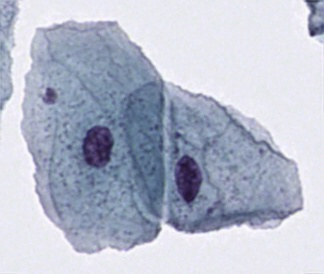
ThinPrep urine specimen, Pap stain; focal planes merged into one sharp picture.
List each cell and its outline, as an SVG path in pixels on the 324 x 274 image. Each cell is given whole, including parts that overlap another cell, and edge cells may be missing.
Superficial squamous cell at d="M129 96L124 107V125L132 152L136 187L144 206L158 219L184 233H207L242 225L254 229H272L303 208L304 197L297 165L281 154L266 129L250 117L226 105H220L216 99L207 95L192 93L176 85L162 83L158 79L144 83Z"
Superficial squamous cell at d="M42 27L32 39V67L24 80L22 135L36 165L34 185L42 208L49 219L64 232L70 245L81 253H98L108 247L126 251L154 241L162 229L160 211L166 192L161 77L142 49L130 41L115 21H68Z"
In this view: 2 superficial squamous cells.